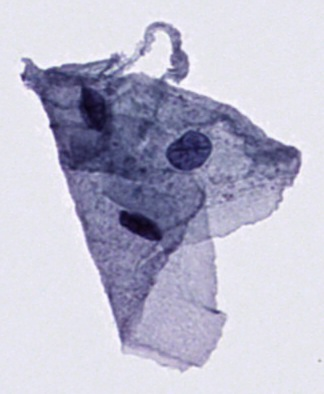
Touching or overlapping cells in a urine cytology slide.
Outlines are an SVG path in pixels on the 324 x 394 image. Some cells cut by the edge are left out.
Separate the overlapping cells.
In this view: 3 superficial squamous cells.
Superficial squamous cell at d="M22 57L21 76L26 87L43 107L60 164L74 173L98 178L119 188H148L153 183L163 156V125L170 101L169 80L156 75L140 74L108 58L84 57L33 66Z"
Superficial squamous cell at d="M85 110L87 141L72 156L65 169L90 171L95 174L101 189L118 204L126 221L135 230L160 240L168 247H176L188 239L204 235L224 237L238 227L266 219L280 205L283 193L294 183L302 164V155L296 147L270 138L233 107L191 91L176 89L168 83L140 73L114 78L108 84L106 92L97 96L94 104Z"
Superficial squamous cell at d="M94 91L100 105V116L92 127L90 141L64 165L70 195L76 203V214L84 229L86 244L98 267L100 281L116 318L122 349L128 355L148 359L178 371L201 367L210 359L222 337L228 318L216 305V247L204 211V194L191 173L166 153V131L149 107L128 105L116 109L104 96Z"